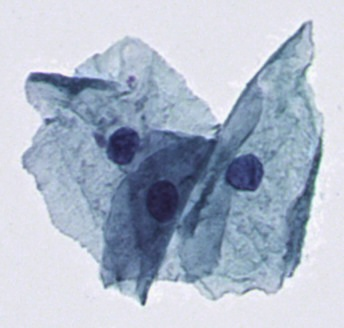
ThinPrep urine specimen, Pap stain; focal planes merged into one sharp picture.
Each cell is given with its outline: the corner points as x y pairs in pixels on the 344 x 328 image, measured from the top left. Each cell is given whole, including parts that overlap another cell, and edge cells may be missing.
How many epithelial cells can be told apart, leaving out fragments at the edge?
3 superficial squamous cells.
- [128 36 117 41 106 52 100 52 82 63 72 76 34 72 24 82 24 94 44 120 22 155 22 166 33 176 47 204 48 216 55 227 97 258 102 283 136 301 144 302 149 288 164 267 174 230 212 180 218 123 208 104 194 94 177 71 142 40]: superficial squamous cell
- [312 22 306 22 267 59 238 98 214 140 205 145 191 164 190 195 186 210 177 224 171 257 181 279 195 285 210 300 218 300 229 294 238 296 254 291 274 294 282 288 284 280 300 262 316 192 316 176 322 160 324 118 316 108 314 90 306 78 314 56]: superficial squamous cell
- [227 144 200 137 178 141 141 162 119 187 103 231 103 287 136 277 194 283 217 271 220 247 232 212 235 182 234 155]: superficial squamous cell